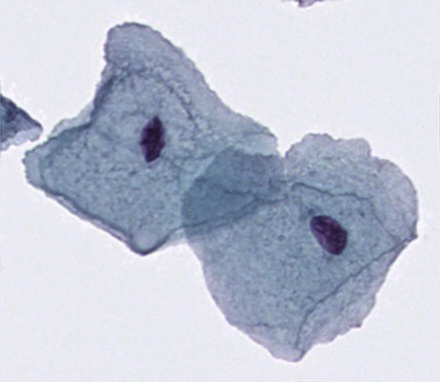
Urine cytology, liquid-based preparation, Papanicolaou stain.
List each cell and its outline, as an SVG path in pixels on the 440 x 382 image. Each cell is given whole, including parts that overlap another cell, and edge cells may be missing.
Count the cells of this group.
Cells identified: 2 superficial squamous cells.
Superficial squamous epithelial cell at d="M24 157V175L27 182L66 207L76 217L120 239L138 255H150L242 221L262 204L276 199L286 184V169L278 153V141L274 135L250 118L225 106L208 87L185 52L152 27L141 23H120L106 33L104 68L93 100L85 110L57 124L50 133V139L30 149Z"
Superficial squamous epithelial cell at d="M366 139H335L325 133H311L303 136L284 155L258 156L245 155L240 151H224L208 165L185 195L182 215L186 241L200 257L206 287L214 302L232 326L281 361L296 363L310 347L328 343L338 335L359 327L374 306L388 269L407 244L412 243L418 235L420 209L416 188L392 162L373 157Z"